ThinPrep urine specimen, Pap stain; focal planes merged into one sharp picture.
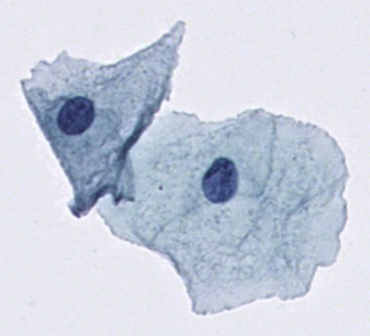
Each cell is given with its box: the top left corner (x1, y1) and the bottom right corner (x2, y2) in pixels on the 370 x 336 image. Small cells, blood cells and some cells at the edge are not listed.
- x1=21, y1=22, x2=185, y2=218: superficial squamous epithelial cell
- x1=97, y1=108, x2=349, y2=316: superficial squamous epithelial cell
2 superficial squamous cells.